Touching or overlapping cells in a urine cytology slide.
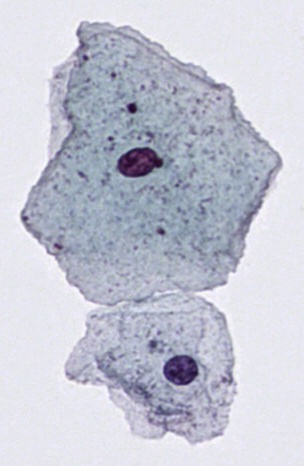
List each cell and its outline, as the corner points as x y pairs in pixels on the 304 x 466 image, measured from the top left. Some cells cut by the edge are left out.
Superficial squamous cell at [82 24 76 33 80 41 79 48 54 69 50 80 50 159 21 211 20 219 24 229 56 258 69 283 97 305 146 301 162 293 201 293 225 284 244 255 250 224 260 211 264 198 282 168 279 155 238 111 234 93 229 86 210 79 202 67 175 60 160 43 146 38 132 27 115 27 110 23]
Superficial squamous cell at [88 313 86 332 69 355 64 367 68 380 105 389 114 405 123 411 136 437 160 439 165 435 177 435 192 443 205 443 225 432 230 423 230 411 236 396 236 353 228 321 213 304 198 295 175 291 100 305]
2 superficial squamous cells.